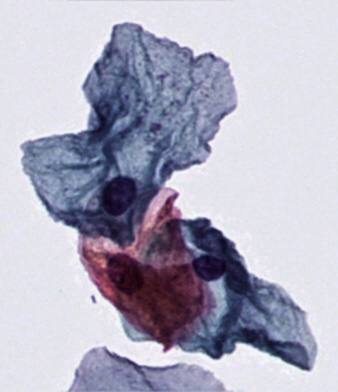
Urine cytology, liquid-based preparation, Papanicolaou stain.
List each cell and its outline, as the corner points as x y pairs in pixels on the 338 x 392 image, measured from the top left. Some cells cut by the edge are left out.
- [134 22 117 24 114 27 110 40 86 76 83 93 91 107 86 131 27 140 21 147 21 168 28 175 37 198 49 216 61 224 77 228 81 234 108 238 119 246 132 245 141 230 153 196 173 172 201 164 210 157 209 144 217 134 221 118 233 111 237 105 233 77 225 60 209 52 196 56 187 46 149 34]: superficial squamous cell
- [106 179 86 198 79 222 77 257 96 288 131 326 161 348 179 347 212 323 219 305 216 287 188 250 179 195 170 184 137 181 124 176]: superficial squamous cell
Cells identified: 2 superficial squamous cells.